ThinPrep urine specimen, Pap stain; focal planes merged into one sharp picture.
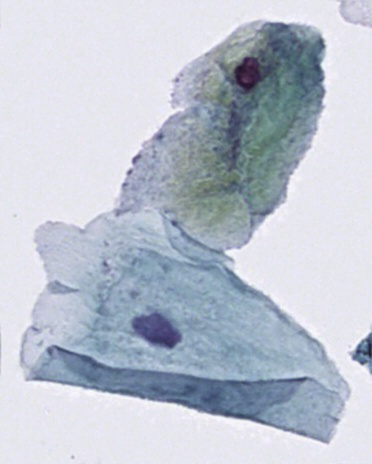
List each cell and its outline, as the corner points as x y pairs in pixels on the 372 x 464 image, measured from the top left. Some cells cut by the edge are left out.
1. Superficial squamous cell: [318 28 308 24 255 20 242 25 226 40 188 64 176 76 172 86 172 103 178 111 138 150 122 183 117 211 120 214 146 210 158 213 164 218 170 238 185 252 221 254 245 245 265 218 285 202 288 196 288 181 312 145 318 130 318 120 326 94 322 68 326 45]
2. Superficial squamous cell: [36 230 34 240 42 256 48 282 30 312 30 324 22 338 20 364 25 379 34 382 57 382 87 390 180 404 204 414 273 426 325 444 331 441 350 397 350 386 338 374 324 346 296 320 278 308 266 294 246 284 234 272 228 257 200 244 182 228 150 210 102 214 84 228 64 222 46 222]
In this view: 2 superficial squamous cells.